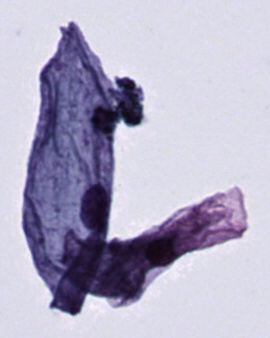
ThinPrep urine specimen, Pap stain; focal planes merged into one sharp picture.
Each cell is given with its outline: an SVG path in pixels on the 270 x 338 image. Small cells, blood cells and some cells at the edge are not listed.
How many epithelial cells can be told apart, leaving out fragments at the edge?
Cells identified: 2 superficial squamous cells.
- d="M75 21L63 26L59 45L39 75L41 107L27 164V181L23 196V230L31 249L33 263L41 279L53 292V307L70 315L80 313L103 256L115 173L113 137L121 117L117 94L111 81L108 80L99 57L91 51Z": superficial squamous epithelial cell
- d="M243 194L239 189H229L207 197L193 206L175 211L165 222L147 229L130 241L108 239L106 224L88 231L69 253L63 281L64 290L76 297L91 293L102 297L111 307L118 309L135 304L149 285L181 256L239 239L247 233L249 219Z": superficial squamous epithelial cell